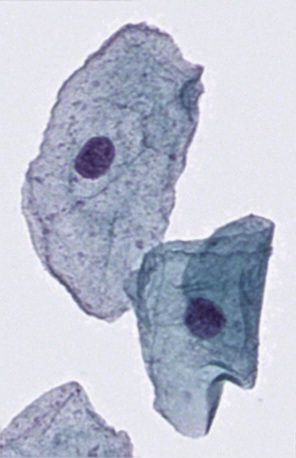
Touching or overlapping cells in a urine cytology slide.
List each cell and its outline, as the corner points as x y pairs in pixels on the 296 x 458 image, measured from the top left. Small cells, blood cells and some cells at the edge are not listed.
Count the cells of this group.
In this view: 2 superficial squamous cells.
Superficial squamous epithelial cell at [149 23 131 23 116 31 87 58 79 70 67 78 58 92 50 121 42 137 40 151 26 171 22 187 22 213 36 255 48 273 68 291 79 308 104 321 116 321 133 307 144 289 148 277 148 259 166 235 168 217 176 200 174 186 186 164 188 145 196 133 199 119 198 99 204 91 201 81 202 66 186 61 173 38 166 31]
Superficial squamous epithelial cell at [264 217 246 215 226 224 202 241 166 241 146 255 128 283 128 293 138 323 142 357 154 387 154 409 184 436 200 439 207 434 216 415 222 389 226 384 236 383 246 391 256 385 260 313 274 237 273 223]